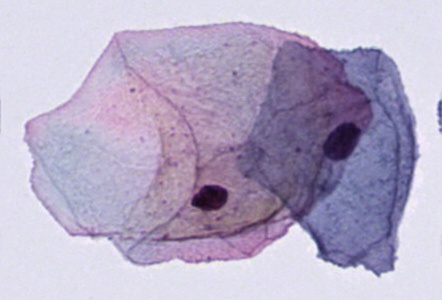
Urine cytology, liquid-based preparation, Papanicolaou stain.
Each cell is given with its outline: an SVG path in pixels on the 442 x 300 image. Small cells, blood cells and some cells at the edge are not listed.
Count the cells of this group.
In this view: 2 superficial squamous cells.
- d="M366 98L350 84L337 52L320 48L313 39L301 34L250 22H225L165 30H123L112 37L91 72L69 100L51 112L31 118L23 129L25 144L33 157L31 187L41 204L71 235L108 238L128 261L139 266H152L170 260L203 264L213 260L255 256L286 234L295 221L310 213L318 200L337 184L341 166L360 138L367 114Z": superficial squamous cell
- d="M293 44L275 60L269 95L239 154V166L255 184L272 193L287 206L315 241L317 254L322 261L341 268L361 266L379 276L388 274L395 265L399 249L397 230L407 206L419 158L417 124L405 96L401 74L390 57L378 48L335 52L318 46Z": superficial squamous cell